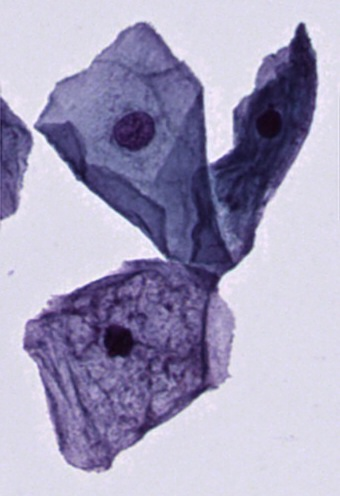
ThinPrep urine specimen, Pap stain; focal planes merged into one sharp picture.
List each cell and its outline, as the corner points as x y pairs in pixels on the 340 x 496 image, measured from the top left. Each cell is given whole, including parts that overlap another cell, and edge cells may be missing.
1. Superficial squamous epithelial cell: [136 22 121 31 113 43 101 51 84 71 64 79 57 85 36 122 36 129 88 190 145 233 167 259 195 270 216 274 213 265 222 257 222 237 212 176 206 162 204 89 192 70 176 58 152 25]
2. Superficial squamous epithelial cell: [303 23 296 26 289 45 263 59 256 74 253 92 241 99 234 108 234 149 187 178 186 188 195 217 191 259 194 266 224 274 247 255 254 244 264 208 294 164 307 138 318 93 318 61]
3. Superficial squamous epithelial cell: [214 272 170 260 129 260 110 275 80 286 69 294 52 297 46 302 46 308 29 321 24 329 22 346 40 370 50 421 54 426 58 448 67 463 89 472 106 472 120 450 138 442 158 424 180 414 202 392 217 388 228 378 228 361 236 320 218 293 218 277]
In this view: 3 superficial squamous cells.